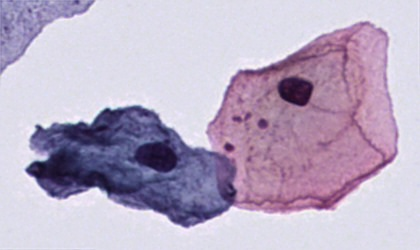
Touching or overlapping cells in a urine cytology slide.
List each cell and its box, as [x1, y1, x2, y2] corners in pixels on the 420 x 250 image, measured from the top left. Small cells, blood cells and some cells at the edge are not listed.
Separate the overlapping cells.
2 superficial squamous cells.
- [206, 21, 398, 215]: superficial squamous epithelial cell
- [26, 106, 237, 228]: superficial squamous epithelial cell